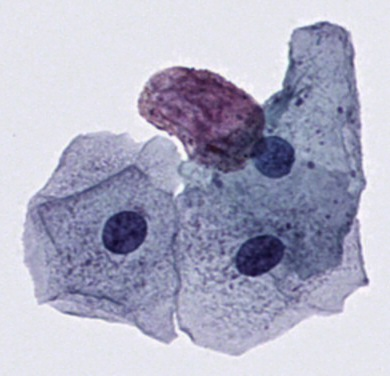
Touching or overlapping cells in a urine cytology slide.
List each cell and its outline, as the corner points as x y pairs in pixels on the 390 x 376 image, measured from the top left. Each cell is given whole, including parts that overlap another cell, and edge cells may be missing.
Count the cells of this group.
In this view: 4 superficial squamous cells.
1. Superficial squamous cell: [147 80 137 100 139 114 155 128 179 139 194 161 218 170 231 170 242 165 251 156 265 130 265 112 247 92 209 70 183 66 163 69]
2. Superficial squamous cell: [345 28 331 22 319 22 295 29 289 39 289 62 279 92 267 100 256 117 246 125 204 144 191 159 182 164 181 177 185 184 183 196 194 206 203 230 197 267 205 283 215 284 229 275 241 274 249 278 269 278 293 291 300 284 329 279 356 262 356 240 359 231 357 211 367 182 363 172 361 103 355 75 355 48]
3. Superficial squamous cell: [82 134 63 150 53 176 45 188 30 199 27 208 27 220 23 230 23 257 33 278 37 302 51 304 59 311 73 316 132 324 153 339 169 344 175 340 173 312 181 291 181 274 175 246 181 226 175 198 181 179 181 156 177 146 167 136 156 136 145 144 138 144 125 134]
4. Superficial squamous cell: [261 132 249 132 233 141 218 164 184 162 181 173 185 187 175 200 177 221 171 238 171 254 181 283 175 307 175 323 197 346 232 356 239 356 257 344 281 336 313 314 329 316 340 313 349 295 367 286 369 279 361 252 357 195 347 184 329 176 299 172 272 174 253 165 251 157 265 137]